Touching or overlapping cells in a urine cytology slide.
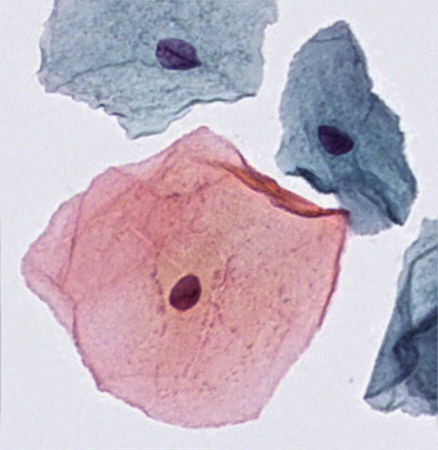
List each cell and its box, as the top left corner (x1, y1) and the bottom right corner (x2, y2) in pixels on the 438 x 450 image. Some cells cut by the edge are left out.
Superficial squamous cell at x1=37, y1=1, x2=277, y2=139
Superficial squamous cell at x1=275, y1=21, x2=417, y2=235
Superficial squamous cell at x1=21, y1=127, x2=351, y2=429
In this view: 3 superficial squamous cells.